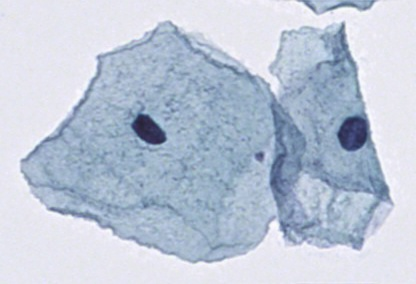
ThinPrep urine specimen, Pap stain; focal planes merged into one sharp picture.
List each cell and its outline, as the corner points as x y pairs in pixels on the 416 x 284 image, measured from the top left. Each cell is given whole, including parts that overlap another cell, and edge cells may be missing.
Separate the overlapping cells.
In this view: 2 superficial squamous cells.
- [338 22 324 28 304 26 283 31 270 66 270 72 278 82 274 105 278 152 270 174 270 184 278 206 280 230 288 246 312 244 316 248 346 246 358 250 379 229 392 210 392 198 380 166 358 82 358 66 350 54 346 28]: superficial squamous cell
- [158 24 146 36 99 56 96 74 81 101 63 123 20 162 20 172 37 199 55 212 94 221 120 238 163 254 178 256 186 262 219 262 224 258 246 254 261 243 281 204 297 182 302 170 302 155 306 143 302 132 281 108 268 82 197 32 186 32 172 22]: superficial squamous cell